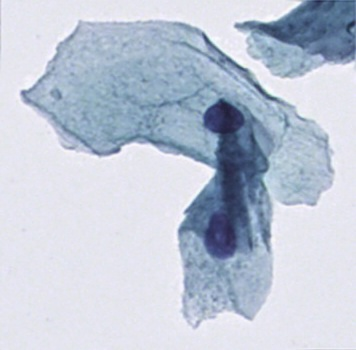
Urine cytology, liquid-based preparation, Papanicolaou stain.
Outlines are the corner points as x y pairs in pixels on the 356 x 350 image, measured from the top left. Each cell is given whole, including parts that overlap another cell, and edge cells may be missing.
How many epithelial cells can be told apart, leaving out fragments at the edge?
Cells identified: 2 superficial squamous cells.
Superficial squamous epithelial cell at [20 95 25 104 30 105 56 129 59 140 66 149 107 157 116 153 124 143 152 143 165 153 190 156 215 167 226 177 238 181 244 195 264 189 276 201 287 205 318 203 322 193 334 181 332 151 324 129 303 117 290 103 266 92 249 70 213 46 201 30 185 23 81 21 59 45 44 75]
Superficial squamous epithelial cell at [259 159 239 159 222 163 217 174 191 203 178 228 178 245 184 272 182 312 184 319 193 327 227 311 248 321 253 320 270 293 274 203 264 182 264 164]